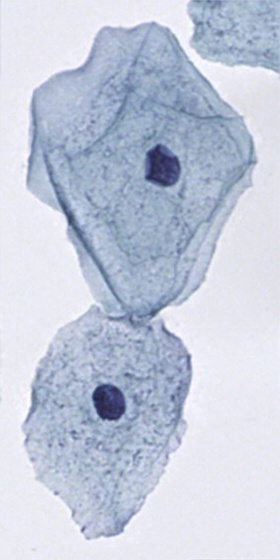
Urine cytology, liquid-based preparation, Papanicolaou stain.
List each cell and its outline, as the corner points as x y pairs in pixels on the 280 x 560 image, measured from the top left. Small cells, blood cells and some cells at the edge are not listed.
1. Superficial squamous cell: [155 22 144 22 132 28 105 27 98 32 82 67 58 72 35 90 30 102 30 155 26 174 26 186 30 192 66 217 68 238 78 252 82 274 101 309 113 318 129 318 138 322 152 319 162 308 182 303 201 285 223 226 240 194 252 183 252 172 256 166 254 142 240 116 193 67 176 36]
2. Superficial squamous cell: [98 304 83 313 78 320 60 328 54 336 48 351 36 367 32 384 32 404 22 428 24 448 32 460 34 474 42 484 68 504 71 515 83 534 92 540 111 538 121 533 133 515 142 508 146 497 163 476 170 454 179 447 186 432 184 402 192 380 192 360 186 346 161 319 122 310 106 310]
Cells identified: 2 superficial squamous cells.